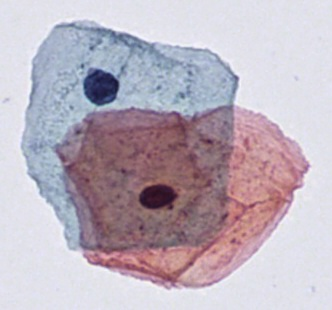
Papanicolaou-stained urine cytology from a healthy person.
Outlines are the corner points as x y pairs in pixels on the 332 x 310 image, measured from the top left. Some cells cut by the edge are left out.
- [55 26 32 63 32 91 26 109 22 151 30 177 38 183 44 199 53 206 64 223 68 245 80 250 145 251 183 245 203 245 225 229 230 218 226 184 230 164 234 98 238 89 238 77 225 61 207 49 186 49 162 43 149 43 127 33 116 33 90 21 75 21]: superficial squamous cell
- [310 165 300 145 285 136 276 123 258 111 243 107 210 111 191 121 174 113 100 112 87 123 68 164 68 181 82 220 84 258 96 267 164 289 203 289 212 286 236 271 268 239 282 217 288 213 295 192 306 181]: superficial squamous cell
2 superficial squamous cells.